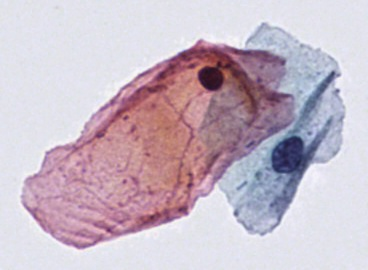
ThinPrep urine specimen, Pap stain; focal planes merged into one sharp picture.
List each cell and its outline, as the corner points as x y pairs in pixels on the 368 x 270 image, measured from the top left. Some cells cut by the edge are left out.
1. Superficial squamous epithelial cell: [268 23 259 25 248 37 234 66 209 102 197 126 205 152 206 167 223 191 237 224 257 236 272 232 281 223 299 182 309 166 315 163 329 164 334 160 341 148 348 121 347 106 336 89 336 82 342 75 337 62 330 56 297 42 279 27]
2. Superficial squamous epithelial cell: [284 58 268 49 236 49 198 41 182 53 156 63 132 79 105 106 100 107 89 118 79 138 72 143 57 145 46 153 39 171 28 177 22 185 22 205 38 225 53 238 75 249 90 249 122 235 140 233 145 229 182 219 192 211 201 197 214 191 238 161 266 143 270 137 290 127 294 121 300 101 284 85]
2 superficial squamous cells.